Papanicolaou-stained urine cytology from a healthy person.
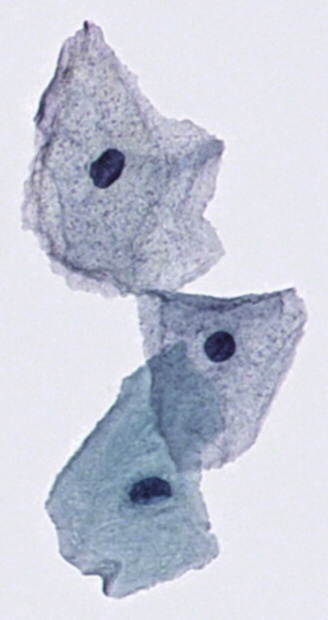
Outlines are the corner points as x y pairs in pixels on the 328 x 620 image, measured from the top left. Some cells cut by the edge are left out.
Superficial squamous cell at [87 22 63 44 52 82 40 99 34 119 36 153 24 184 20 211 22 225 37 237 38 244 49 256 52 270 64 277 71 288 80 292 96 292 108 298 178 290 204 276 224 253 212 224 204 217 204 211 216 189 224 143 190 120 169 120 154 110 140 91 133 73 116 58 112 48 105 43 99 27 93 22]
Superficial squamous cell at [296 291 287 289 268 294 242 294 235 298 213 298 175 290 148 290 138 294 138 324 150 382 150 403 159 432 170 453 180 464 198 466 204 470 217 470 237 459 255 442 272 401 288 376 296 348 304 336 308 314]
Superficial squamous cell at [176 346 166 348 148 359 142 368 123 380 116 402 90 432 76 454 67 461 46 498 46 510 58 531 61 554 82 573 100 579 103 591 112 598 124 598 172 580 186 570 202 568 220 553 220 542 210 528 206 503 200 492 200 480 205 462 207 460 219 461 224 456 228 413 215 383 186 350]
In this view: 3 superficial squamous cells.